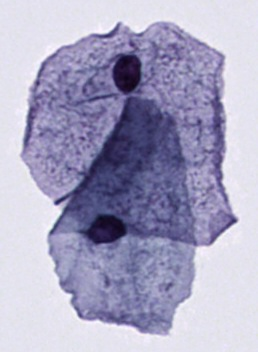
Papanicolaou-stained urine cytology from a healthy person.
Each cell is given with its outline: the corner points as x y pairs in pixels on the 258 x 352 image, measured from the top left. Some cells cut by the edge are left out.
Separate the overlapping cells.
Cells identified: 2 superficial squamous cells.
Superficial squamous epithelial cell at [45 58 29 91 27 129 21 156 39 188 52 201 81 220 115 218 133 234 165 238 191 246 213 244 236 222 237 217 231 210 223 184 227 119 222 101 225 57 220 51 195 39 171 22 155 22 139 34 123 24 117 24 107 34 87 34]
Superficial squamous epithelial cell at [132 98 127 102 119 125 80 187 65 203 63 213 49 232 47 242 59 285 69 294 73 309 80 318 133 326 145 334 165 336 171 332 176 308 191 296 195 280 191 204 185 185 183 156 171 118 151 101]